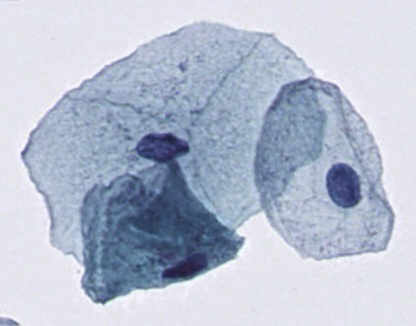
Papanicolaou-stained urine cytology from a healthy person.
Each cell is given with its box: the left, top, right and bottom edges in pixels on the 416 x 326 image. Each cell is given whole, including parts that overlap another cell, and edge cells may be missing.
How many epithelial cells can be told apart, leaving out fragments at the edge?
In this view: 3 superficial squamous cells.
Superficial squamous epithelial cell at left=22, top=21, right=326, bottom=278
Superficial squamous epithelial cell at left=254, top=78, right=394, bottom=261
Superficial squamous epithelial cell at left=82, top=161, right=244, bottom=303